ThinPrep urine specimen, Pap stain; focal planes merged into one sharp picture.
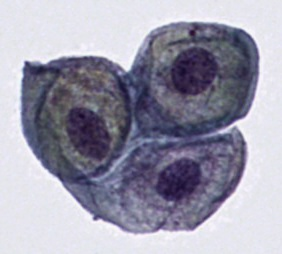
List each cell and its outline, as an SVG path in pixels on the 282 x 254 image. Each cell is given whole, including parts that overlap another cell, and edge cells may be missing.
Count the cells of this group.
3 superficial squamous cells.
1. Superficial squamous epithelial cell: d="M244 30L220 23L176 21L159 26L148 34L137 51L132 69L125 79V96L138 127L145 135L166 139H194L221 131L244 118L253 103L259 80L257 45Z"
2. Superficial squamous epithelial cell: d="M27 62L23 68L21 127L36 157L94 217L119 225L130 233H153L159 230L163 209L149 195L147 177L153 164L151 142L162 138L163 134L157 127V113L142 88L121 65L97 55H71L49 63Z"
3. Superficial squamous epithelial cell: d="M242 132L239 129H231L201 137H147L135 145L124 158L117 174V225L128 233H155L161 229H196L232 196L241 182L249 155Z"